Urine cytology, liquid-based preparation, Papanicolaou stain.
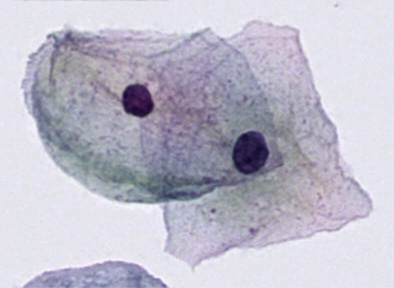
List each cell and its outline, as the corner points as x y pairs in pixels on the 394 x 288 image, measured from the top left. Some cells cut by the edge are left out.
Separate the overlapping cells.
2 superficial squamous cells.
1. Superficial squamous cell: [27 60 23 76 23 98 37 123 45 150 63 172 88 190 113 201 165 204 173 200 191 200 203 196 213 188 252 172 271 140 271 108 255 80 253 70 229 40 221 39 213 30 207 28 188 36 151 30 81 32 64 28 51 33 43 46]
2. Superficial squamous cell: [293 26 275 26 263 20 253 20 228 40 222 40 209 30 195 32 167 54 155 72 151 83 151 100 141 118 145 160 157 200 163 206 163 222 167 230 165 251 190 266 197 266 199 262 215 258 234 248 263 248 313 236 318 232 335 232 351 221 366 218 373 211 369 194 356 182 341 158 337 131 323 110 310 66 301 48 299 33]